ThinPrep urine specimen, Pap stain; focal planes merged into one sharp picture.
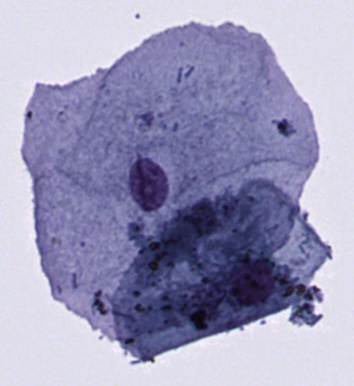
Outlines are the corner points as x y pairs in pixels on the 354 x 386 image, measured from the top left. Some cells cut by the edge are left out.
- [249 27 227 23 211 27 200 27 195 23 174 26 146 39 108 70 99 70 58 85 36 83 28 102 22 155 31 169 37 222 35 244 41 267 49 279 51 295 88 320 93 330 102 331 109 339 119 341 122 345 130 344 146 333 216 322 224 303 238 282 283 247 292 233 302 187 320 160 311 128 312 112 293 89 289 75 281 67 269 44 257 31]: superficial squamous cell
- [332 249 302 216 296 200 269 181 251 181 227 195 199 200 180 212 159 237 141 249 115 289 115 336 128 354 139 361 151 361 159 353 236 329 283 311 305 295 307 285 319 267 333 257]: superficial squamous cell
2 superficial squamous cells.